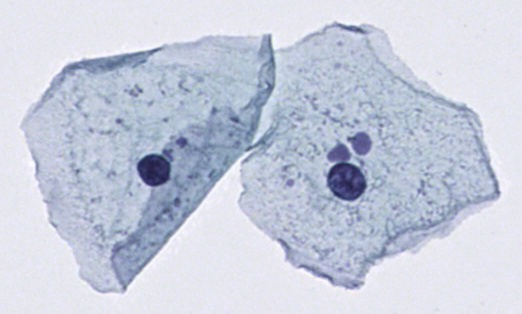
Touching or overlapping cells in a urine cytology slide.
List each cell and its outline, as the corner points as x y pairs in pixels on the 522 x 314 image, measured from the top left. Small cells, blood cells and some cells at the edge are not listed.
Superficial squamous epithelial cell at [270 35 209 35 197 41 171 43 151 51 135 51 75 61 59 72 39 101 29 109 23 118 22 129 35 160 35 174 47 205 49 221 75 253 83 281 101 293 123 293 183 221 201 205 214 184 247 151 255 139 261 113 277 80 275 51]
Superficial squamous epithelial cell at [330 23 290 47 277 51 271 59 267 70 269 93 265 99 267 127 241 161 239 175 243 191 239 197 239 207 255 225 283 247 285 257 292 266 305 269 341 288 359 289 363 287 367 271 375 264 398 253 415 253 431 240 444 237 461 221 495 203 501 195 501 189 491 168 481 119 463 103 445 99 411 73 398 60 381 29 367 23]
2 superficial squamous cells.